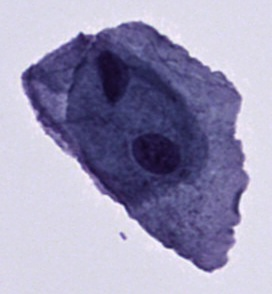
Urine cytology, liquid-based preparation, Papanicolaou stain.
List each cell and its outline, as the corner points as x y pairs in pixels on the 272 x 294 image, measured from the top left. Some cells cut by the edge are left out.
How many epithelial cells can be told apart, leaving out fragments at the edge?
In this view: 2 superficial squamous cells.
Superficial squamous cell at [20 79 22 89 46 135 64 152 78 159 104 192 121 202 131 203 148 195 166 193 203 176 210 158 210 145 191 105 146 59 125 44 117 29 106 29 98 35 78 34 66 45 43 56 36 65 27 68]
Superficial squamous cell at [88 36 78 49 64 96 58 137 60 144 80 161 97 188 126 207 156 241 206 271 222 269 228 261 228 254 236 239 236 227 240 223 240 197 250 183 250 177 244 169 243 147 234 134 236 115 242 102 240 93 224 74 208 69 204 63 190 57 181 45 144 23 134 21]